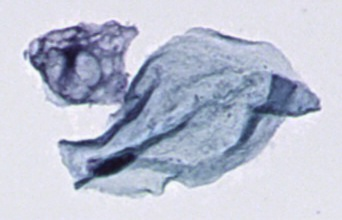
Papanicolaou-stained urine cytology from a healthy person.
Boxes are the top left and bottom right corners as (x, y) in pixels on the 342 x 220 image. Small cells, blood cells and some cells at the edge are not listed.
1. Superficial squamous cell: (25, 20), (139, 106)
2. Superficial squamous cell: (57, 28), (321, 198)
In this view: 2 superficial squamous cells.